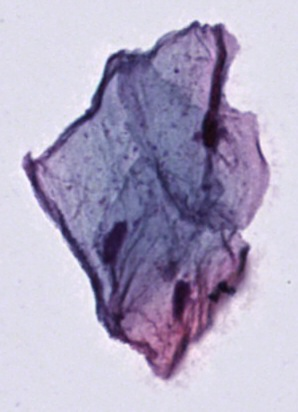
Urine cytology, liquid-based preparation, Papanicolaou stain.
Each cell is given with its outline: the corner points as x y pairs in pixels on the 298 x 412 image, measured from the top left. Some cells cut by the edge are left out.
- [114 54 108 61 107 71 116 76 129 130 140 144 145 158 154 166 165 197 179 214 194 224 223 232 239 232 248 227 269 186 269 166 259 147 259 124 256 116 231 108 225 96 229 66 239 50 239 42 223 24 191 24 167 33 149 52 121 50]: superficial squamous cell
- [119 50 105 64 103 79 94 92 89 110 62 131 43 154 25 155 23 170 31 182 39 205 59 228 69 250 85 268 93 284 97 300 97 317 112 338 129 344 143 355 158 377 170 380 180 373 187 362 192 345 204 337 210 327 209 318 200 306 197 287 188 277 201 234 209 231 227 238 231 234 237 234 243 224 234 217 223 200 222 165 211 152 214 144 223 138 225 133 222 114 200 107 181 84 167 78 158 70 149 52]: superficial squamous cell
2 superficial squamous cells.